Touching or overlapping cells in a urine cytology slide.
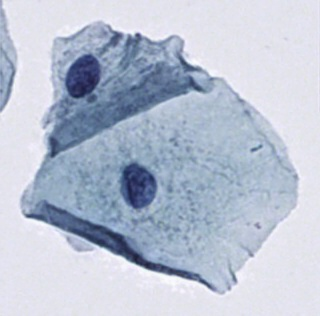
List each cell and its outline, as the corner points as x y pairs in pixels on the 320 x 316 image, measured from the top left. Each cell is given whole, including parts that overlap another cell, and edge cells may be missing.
- [212 79 202 69 182 60 184 41 180 36 171 36 155 42 140 34 122 34 106 22 94 22 78 33 56 38 50 52 54 100 42 117 48 149 65 150 74 147 116 122 154 108 168 98 182 96 189 91 205 92 210 88]: superficial squamous epithelial cell
- [167 58 150 66 130 83 109 89 47 131 48 152 20 198 20 210 26 218 48 222 64 230 68 235 68 242 76 251 84 252 96 246 105 248 147 270 194 280 208 286 213 292 226 294 235 286 241 265 256 254 274 226 295 206 298 200 298 174 276 130 259 111 242 100 228 83 210 77 200 67 184 62 180 56]: superficial squamous epithelial cell
In this view: 2 superficial squamous cells.